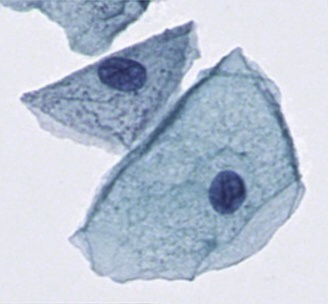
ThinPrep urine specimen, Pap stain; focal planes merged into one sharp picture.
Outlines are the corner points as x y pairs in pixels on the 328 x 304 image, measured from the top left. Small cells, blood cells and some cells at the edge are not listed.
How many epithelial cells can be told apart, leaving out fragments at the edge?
Cells identified: 2 superficial squamous cells.
Superficial squamous cell at [196 28 193 23 176 26 140 44 108 54 50 86 25 94 21 98 22 104 36 116 41 127 58 138 100 148 116 156 128 156 137 150 143 150 152 144 154 137 175 114 180 102 181 84 187 71 200 56]
Superficial squamous cell at [242 48 234 49 218 64 198 74 195 83 179 97 163 123 140 146 110 168 102 178 83 224 70 237 72 246 87 257 92 270 98 275 117 282 157 278 192 280 206 270 234 266 262 250 304 198 306 188 300 176 294 140 280 106 280 90 258 65 249 60]